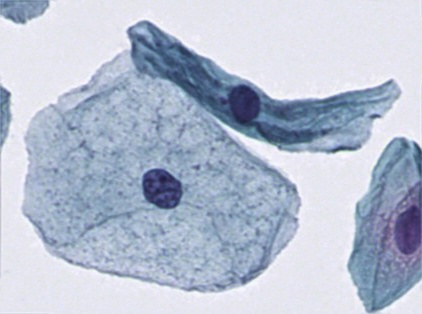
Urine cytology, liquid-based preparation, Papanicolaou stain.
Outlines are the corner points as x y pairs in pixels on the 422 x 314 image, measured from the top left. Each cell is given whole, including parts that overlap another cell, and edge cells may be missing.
- [127 31 131 43 129 57 134 68 142 76 173 83 227 126 287 153 342 153 361 148 371 137 374 121 389 111 401 93 395 82 387 81 378 87 348 91 329 99 273 99 257 86 191 51 179 39 163 33 151 21 133 23]: superficial squamous epithelial cell
- [31 119 25 132 29 170 23 190 23 215 33 223 47 251 71 265 181 291 222 293 257 278 297 233 297 215 301 199 293 183 279 169 247 149 217 121 201 101 169 78 152 58 136 47 105 63 88 85 63 94 58 102 41 109]: superficial squamous epithelial cell
- [407 137 397 137 389 143 373 168 368 192 355 205 355 237 347 269 364 309 371 313 379 313 388 308 393 301 401 299 421 279 421 152 419 145]: superficial squamous epithelial cell
3 superficial squamous cells.